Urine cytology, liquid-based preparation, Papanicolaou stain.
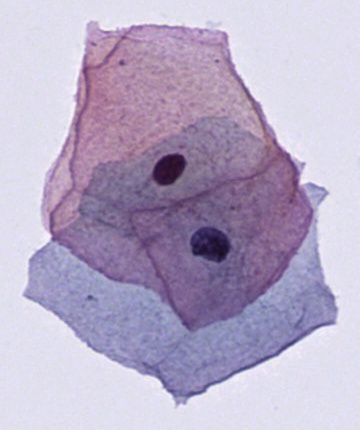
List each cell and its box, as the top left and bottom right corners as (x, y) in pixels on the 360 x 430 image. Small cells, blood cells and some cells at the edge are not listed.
Superficial squamous cells: (40, 23), (314, 327); (24, 119), (340, 407)
2 superficial squamous cells.